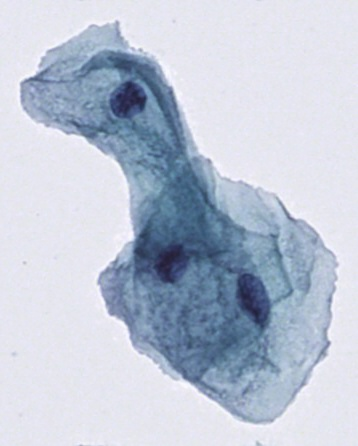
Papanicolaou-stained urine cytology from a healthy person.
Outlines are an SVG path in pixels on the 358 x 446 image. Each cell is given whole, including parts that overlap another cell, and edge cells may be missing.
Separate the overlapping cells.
In this view: 2 superficial squamous cells.
- d="M44 54L36 76L21 84V103L26 113L47 127L80 135L117 161L128 179L131 192V219L137 239L152 257L160 260L192 259L225 253L233 241L213 221L211 197L217 173L208 159L197 154L195 141L171 85L167 83L154 58L147 53L129 51L117 23L93 25L66 44Z": superficial squamous cell
- d="M198 157L170 184L156 210L137 229V237L129 246V279L121 281L114 274L105 272L100 280L101 290L109 312L128 324L133 347L154 360L169 377L192 383L240 421L251 425H269L288 408L309 381L315 365L329 351V325L337 284V260L323 245L317 231L310 224L291 217L271 191L258 189L242 181L219 177L210 160Z": superficial squamous cell